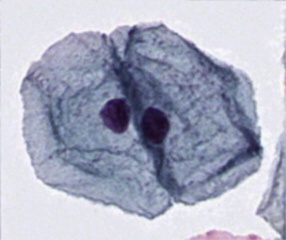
Papanicolaou-stained urine cytology from a healthy person.
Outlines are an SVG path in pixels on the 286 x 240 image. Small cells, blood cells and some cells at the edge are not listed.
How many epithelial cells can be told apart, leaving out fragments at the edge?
Cells identified: 2 superficial squamous cells.
1. Superficial squamous epithelial cell: d="M117 26L107 36L113 54V72L117 86L131 112L142 144L153 160V172L157 182L170 198L179 204H198L234 189L257 172L263 160L261 130L257 123L255 90L248 75L209 56L159 22Z"
2. Superficial squamous epithelial cell: d="M65 36L49 47L30 66L19 89L25 108L23 137L37 178L55 190L91 200L95 204L115 206L128 214L144 218L163 216L175 200L177 174L167 150L169 116L158 102L152 84L135 66L122 58L109 36L95 30Z"